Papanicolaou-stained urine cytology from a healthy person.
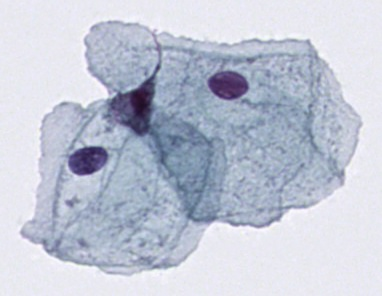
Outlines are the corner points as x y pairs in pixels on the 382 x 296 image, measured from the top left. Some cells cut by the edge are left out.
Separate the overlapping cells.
Cells identified: 2 superficial squamous cells.
1. Superficial squamous epithelial cell: [85 27 83 57 89 75 109 88 112 111 126 120 137 135 155 147 176 208 187 219 198 223 229 224 265 231 279 222 285 214 328 203 340 193 356 149 361 120 346 101 336 73 306 39 253 38 238 42 218 42 158 33 132 22 101 19]
2. Superficial squamous epithelial cell: [225 155 215 142 191 123 178 118 155 119 153 113 155 88 150 82 109 100 91 102 86 106 73 101 63 102 51 110 41 124 41 182 37 190 34 216 22 228 21 236 41 245 54 258 81 266 93 266 107 274 134 276 147 270 171 268 182 263 192 253 206 227 219 216 227 174]